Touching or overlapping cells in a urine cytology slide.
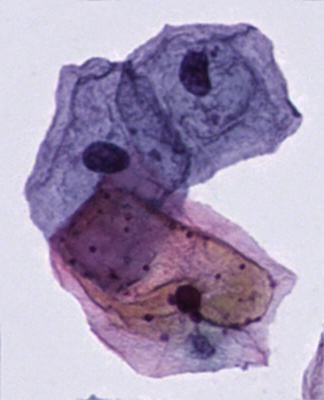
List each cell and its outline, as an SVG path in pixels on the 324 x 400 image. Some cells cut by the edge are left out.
Superficial squamous epithelial cell at d="M252 24L168 25L157 37L131 53L124 62L116 94L117 116L132 134L144 158L166 177L185 186L201 184L220 168L244 159L272 154L301 125L302 114L288 99L286 80L274 59V47Z"
Superficial squamous epithelial cell at d="M92 58L81 66L67 64L60 71L56 88V113L24 185V197L33 222L50 245V256L98 288L108 292H120L145 276L163 248L176 212L186 198L190 182V160L184 142L163 109L150 80L127 62Z"
Superficial squamous epithelial cell at d="M48 239L50 264L55 278L66 292L74 294L79 300L91 331L108 350L122 358L134 371L150 378H169L174 374H196L228 368H260L268 365V326L276 314L277 306L295 286L296 276L270 258L260 244L238 225L202 202L186 198L175 202H158L125 187L108 186L82 204L75 215Z"
Cells identified: 3 superficial squamous cells.